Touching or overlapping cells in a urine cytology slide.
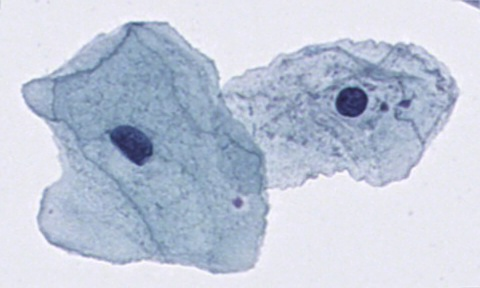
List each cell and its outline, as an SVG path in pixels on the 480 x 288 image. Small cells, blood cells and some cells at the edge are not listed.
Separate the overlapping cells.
2 superficial squamous cells.
Superficial squamous cell at d="M454 78L448 68L424 48L406 42L390 44L380 40H338L312 44L296 52L282 54L262 68H252L239 74L223 86L220 93V111L212 122V130L218 142V164L230 182L244 192H257L264 187L277 190L296 188L318 176H334L339 172H346L370 186H385L390 182L404 180L452 113L458 96Z"
Superficial squamous cell at d="M22 86L23 100L32 112L45 120L54 135L62 166V178L44 190L38 212V226L46 240L72 254L112 264L150 260L164 264L194 266L210 274L246 272L255 265L266 234V219L270 208L266 195V158L247 128L224 106L220 96V78L216 64L211 58L192 48L171 25L164 22H128L110 34L96 36L54 74L30 80Z"